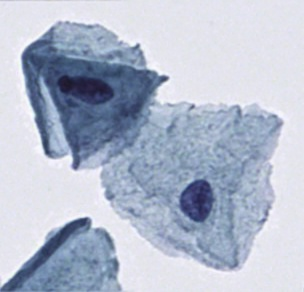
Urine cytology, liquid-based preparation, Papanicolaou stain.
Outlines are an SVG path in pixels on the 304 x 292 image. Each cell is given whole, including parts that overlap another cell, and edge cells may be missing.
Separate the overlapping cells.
Cells identified: 2 superficial squamous cells.
- d="M58 22L40 39L31 43L22 54L26 92L34 109L44 153L50 158H62L68 154L76 170H89L99 167L132 144L143 126L158 87L165 78L147 70L141 49L125 43L98 24Z": superficial squamous cell
- d="M120 122L110 138L107 160L100 168L104 194L117 215L128 220L140 235L167 256L192 258L214 270L234 272L240 269L251 251L254 236L266 224L274 202V190L270 183V158L280 138L282 120L253 104L241 108L236 104L197 106L188 102H154Z": superficial squamous cell